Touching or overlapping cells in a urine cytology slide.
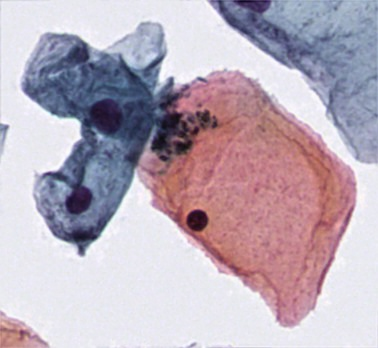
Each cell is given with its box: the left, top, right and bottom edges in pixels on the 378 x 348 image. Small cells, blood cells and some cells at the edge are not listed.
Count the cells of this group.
3 superficial squamous cells.
Superficial squamous cells: left=211, top=0, right=377, bottom=164; left=20, top=22, right=167, bottom=257; left=113, top=71, right=356, bottom=328